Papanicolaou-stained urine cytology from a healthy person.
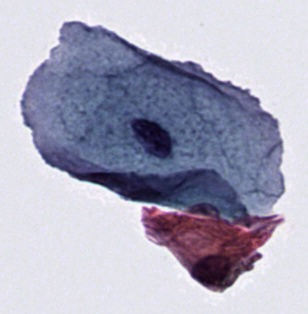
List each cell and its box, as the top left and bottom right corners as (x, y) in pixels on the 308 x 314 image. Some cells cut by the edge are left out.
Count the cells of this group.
2 superficial squamous cells.
Superficial squamous cells: (20, 21), (284, 223); (143, 203), (288, 291)